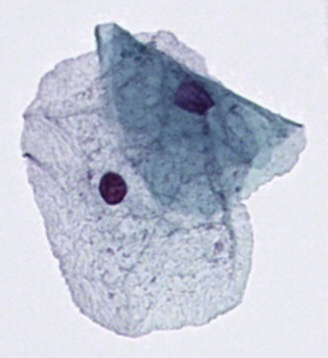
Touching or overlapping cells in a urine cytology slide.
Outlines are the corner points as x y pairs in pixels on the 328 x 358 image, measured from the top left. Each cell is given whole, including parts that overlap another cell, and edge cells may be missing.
1. Superficial squamous epithelial cell: [96 27 94 37 98 46 96 55 100 61 100 81 120 125 122 155 133 172 165 208 195 217 207 217 230 205 246 201 266 181 291 171 306 147 306 130 302 124 239 97 212 79 207 73 203 60 172 32 155 31 134 35 112 23]
2. Superficial squamous epithelial cell: [106 23 97 30 98 49 93 53 60 61 43 76 38 84 35 100 24 111 20 147 26 161 34 199 44 217 49 245 60 261 62 275 68 283 72 301 94 323 125 337 143 337 153 331 206 325 240 305 252 267 252 223 248 209 230 178 228 152 237 141 238 133 227 121 222 106 222 89 218 84 194 77 177 63 140 45 132 35 114 23]
In this view: 2 superficial squamous cells.